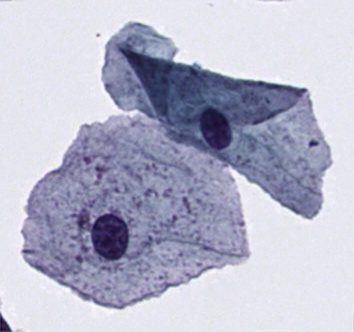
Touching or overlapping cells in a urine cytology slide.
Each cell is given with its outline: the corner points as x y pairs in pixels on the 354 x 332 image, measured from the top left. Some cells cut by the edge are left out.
Superficial squamous cell at [107 42 101 78 103 86 119 108 139 110 159 120 171 138 187 146 203 149 261 187 272 199 295 214 305 218 313 218 319 214 323 204 323 176 331 166 332 156 315 120 311 98 305 89 259 80 230 78 207 72 199 66 179 64 175 60 175 48 171 42 140 22 125 25]
Superficial squamous cell at [27 200 27 218 21 230 22 259 55 282 72 289 81 299 105 308 127 308 147 298 159 297 165 290 185 284 207 269 237 266 247 262 251 256 243 208 232 173 209 152 203 139 193 128 169 126 147 114 118 114 105 122 89 122 83 125 65 152 62 164 57 170 45 174 33 186]
In this view: 2 superficial squamous cells.